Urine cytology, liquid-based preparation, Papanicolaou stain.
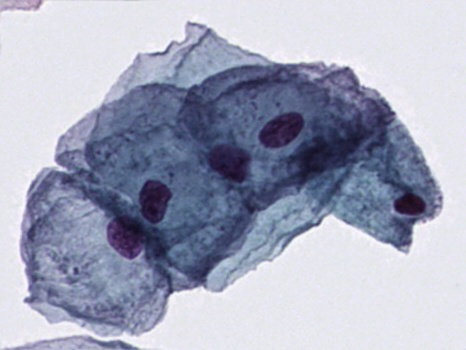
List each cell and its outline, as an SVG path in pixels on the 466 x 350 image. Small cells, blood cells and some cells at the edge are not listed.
Superficial squamous cell at d="M350 63L317 59L301 63L226 66L213 70L198 79L181 97L177 131L210 171L242 203L260 215L279 199L296 197L331 181L356 161L372 141L375 134L374 113L363 92L357 71Z"
Superficial squamous cell at d="M191 21L186 24L181 41L170 44L163 54L132 58L125 74L102 101L85 148L84 164L88 176L118 218L161 247L183 276L195 281L201 288L220 295L243 282L272 257L280 256L299 237L313 230L334 206L339 197L335 182L336 125L326 95L311 75L291 64L250 52L237 43L213 34L206 26Z"
Superficial squamous cell at d="M327 67L320 76L319 86L309 109V120L295 152L293 181L336 221L378 245L409 256V244L415 225L428 223L436 217L443 205L442 187L419 145L379 92L367 83L351 78L338 69Z"
Superficial squamous cell at d="M146 83L130 93L106 100L72 126L56 145L54 161L58 171L68 182L99 207L123 232L142 245L165 280L176 287L201 284L218 271L245 237L257 204L254 168L240 149L222 112L204 93L190 86L172 82Z"
Superficial squamous cell at d="M40 166L30 183L22 217V259L27 274V304L43 323H69L106 337H117L123 333L148 336L156 331L171 301L175 279V260L170 236L129 195L103 181L93 171L83 167L68 169L49 164Z"
Cells identified: 5 superficial squamous cells.